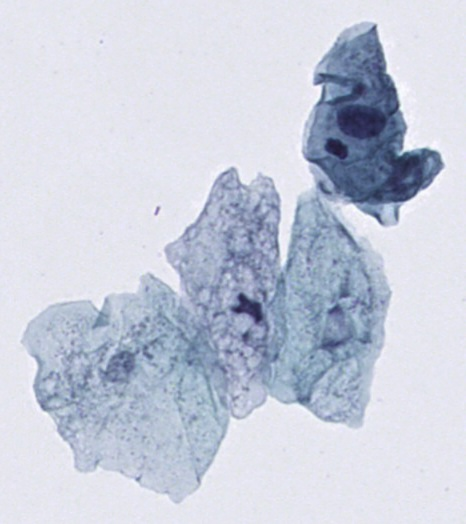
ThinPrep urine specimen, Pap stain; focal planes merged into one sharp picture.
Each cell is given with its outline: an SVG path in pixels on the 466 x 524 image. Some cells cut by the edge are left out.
- d="M365 19L354 22L342 32L313 70L319 108L316 148L319 163L325 173L346 194L358 200L382 227L403 224L439 188L451 172L453 162L437 151L406 157L405 121L394 91L384 39L376 23Z": superficial squamous cell
- d="M389 80L377 83L367 92L324 89L323 98L316 103L307 118L301 153L313 170L316 187L334 204H357L359 200L372 195L392 172L403 154L407 126L399 111L395 88Z": superficial squamous cell
- d="M227 170L214 182L197 220L175 242L167 244L163 252L167 262L179 274V323L185 340V356L189 363L207 378L230 416L243 420L267 398L271 366L279 346L277 310L285 290L279 256L281 207L278 192L271 178L257 176L250 183L244 184L237 171Z": superficial squamous cell
- d="M309 190L299 197L295 205L291 238L279 290L267 309L269 327L265 340L263 377L267 392L275 400L285 404H302L325 422L359 428L371 395L373 366L385 341V317L391 292L386 281L383 260L366 241L352 235L334 205L320 191Z": superficial squamous cell
- d="M43 310L30 322L23 334L22 344L37 361V374L33 382L35 397L39 405L55 420L58 432L70 445L77 470L82 473L93 470L119 472L174 502L185 500L200 486L227 433L231 418L223 391L225 371L206 328L194 309L168 284L152 274H146L141 278L137 291L130 294H111L106 297L101 308L89 300H74L54 304Z": superficial squamous cell
In this view: 5 superficial squamous cells.